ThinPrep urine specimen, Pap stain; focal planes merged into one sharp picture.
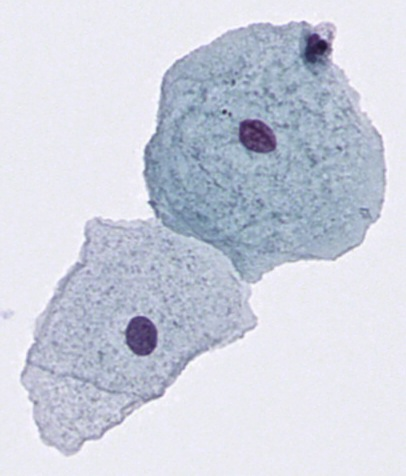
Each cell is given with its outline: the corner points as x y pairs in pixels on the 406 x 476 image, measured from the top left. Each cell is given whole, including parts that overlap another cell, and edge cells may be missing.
1. Superficial squamous cell: [304 22 292 22 283 26 259 22 229 30 176 61 165 72 161 82 157 130 147 143 143 155 143 179 155 216 177 234 203 240 221 251 230 259 239 278 248 284 259 282 265 273 283 263 297 260 333 260 353 250 362 243 367 229 378 219 383 207 385 156 382 138 361 109 359 96 350 86 345 72 332 63 333 43 330 37]
2. Superficial squamous cell: [201 213 174 212 142 220 92 218 87 221 85 241 77 262 60 280 51 302 37 319 35 340 27 352 21 374 21 382 33 404 35 423 46 445 66 456 77 454 85 442 99 439 107 430 119 426 141 404 161 398 195 357 207 350 222 348 235 342 255 328 257 318 249 307 249 282 237 269 233 258 233 246]
2 superficial squamous cells.